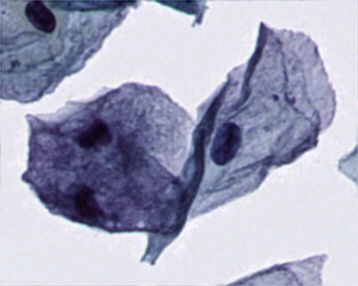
Papanicolaou-stained urine cytology from a healthy person.
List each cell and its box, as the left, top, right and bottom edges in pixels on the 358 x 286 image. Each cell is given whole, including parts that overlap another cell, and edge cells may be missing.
1. Superficial squamous epithelial cell: left=171, top=23, right=336, bottom=217
2. Superficial squamous epithelial cell: left=23, top=83, right=204, bottom=265
In this view: 2 superficial squamous cells.